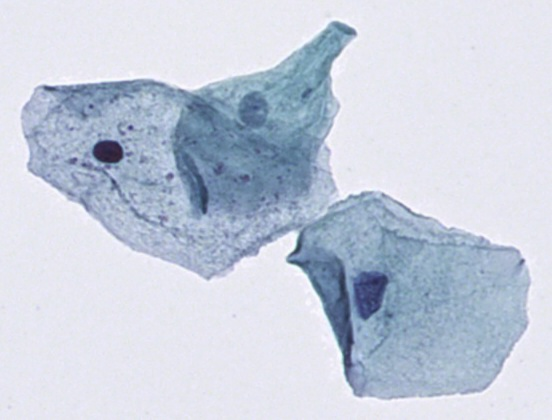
Papanicolaou-stained urine cytology from a healthy person.
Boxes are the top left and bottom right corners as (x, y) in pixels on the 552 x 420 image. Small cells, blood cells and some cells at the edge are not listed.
Superficial squamous cells: (172, 22), (356, 216); (22, 78), (338, 278); (286, 192), (530, 400)
Cells identified: 3 superficial squamous cells.